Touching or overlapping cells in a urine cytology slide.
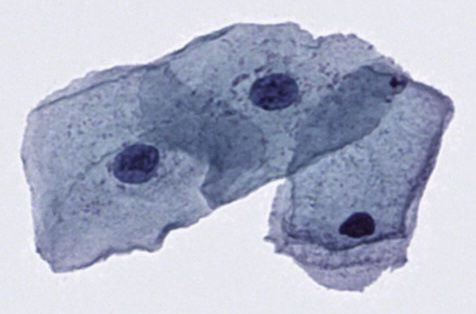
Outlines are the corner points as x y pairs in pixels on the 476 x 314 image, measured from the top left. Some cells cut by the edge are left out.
Superficial squamous cell at [409 77 392 59 380 55 373 46 356 35 336 33 315 39 292 21 276 25 237 23 210 35 196 37 180 51 164 55 150 65 142 66 138 74 138 101 146 131 151 138 161 145 194 153 207 162 208 171 202 194 210 206 221 207 252 193 270 181 284 178 307 167 325 154 361 139 378 125 390 101 409 84]
Superficial squamous cell at [256 123 239 111 228 107 210 106 198 91 188 87 160 61 148 65 122 65 92 71 72 81 68 86 50 94 26 119 20 155 32 195 34 245 56 273 77 271 110 255 122 255 139 249 150 253 157 251 172 229 194 225 213 208 236 200 272 179 268 177 266 141]
Superficial squamous cell at [384 61 348 76 308 111 298 131 292 167 284 183 277 188 272 201 266 241 276 252 294 259 317 284 328 289 363 291 384 271 401 267 406 263 408 244 418 221 418 207 426 183 434 171 445 129 454 115 454 104 448 97 430 85 412 81 399 68]
3 superficial squamous cells.